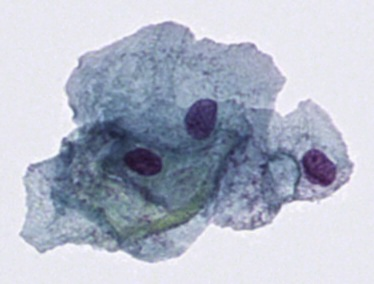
Urine cytology, liquid-based preparation, Papanicolaou stain.
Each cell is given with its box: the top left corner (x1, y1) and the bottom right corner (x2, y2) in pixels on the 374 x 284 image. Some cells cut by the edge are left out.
- x1=65, y1=22, x2=285, y2=218: superficial squamous cell
- x1=213, y1=97, x2=353, y2=231: superficial squamous cell
- x1=21, y1=94, x2=245, y2=262: superficial squamous cell
In this view: 3 superficial squamous cells.